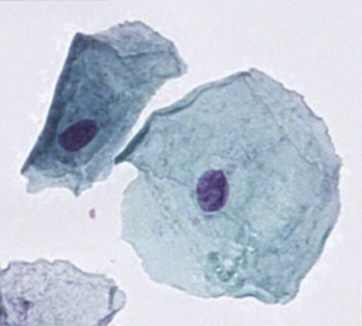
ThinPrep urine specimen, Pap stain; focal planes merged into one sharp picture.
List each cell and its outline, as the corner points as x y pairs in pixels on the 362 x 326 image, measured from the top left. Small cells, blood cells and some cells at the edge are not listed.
1. Superficial squamous cell: [174 44 139 21 127 21 101 33 79 33 73 37 67 61 56 83 45 129 21 169 30 193 63 187 73 194 81 195 95 182 109 177 114 164 125 159 125 153 121 152 149 99 165 81 185 74 187 67]
2. Superficial squamous cell: [248 69 219 81 205 83 173 105 153 111 125 149 123 156 137 167 140 174 123 195 121 235 142 260 148 276 157 283 171 285 198 297 251 297 263 303 279 305 289 302 296 296 302 279 318 259 327 237 337 223 341 207 341 159 333 149 325 121 311 111 300 94 283 87 257 69]
In this view: 2 superficial squamous cells.